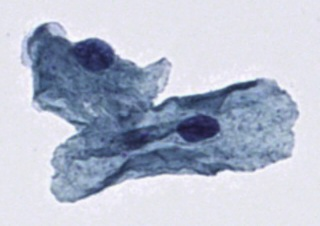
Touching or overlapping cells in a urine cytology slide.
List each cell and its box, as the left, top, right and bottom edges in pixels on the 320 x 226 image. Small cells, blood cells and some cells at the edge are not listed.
Superficial squamous cells: left=22, top=23, right=172, bottom=137; left=50, top=77, right=298, bottom=203
2 superficial squamous cells.